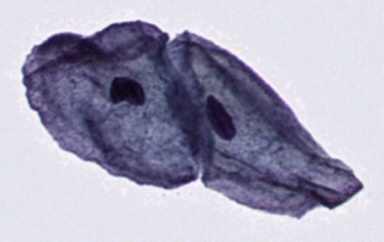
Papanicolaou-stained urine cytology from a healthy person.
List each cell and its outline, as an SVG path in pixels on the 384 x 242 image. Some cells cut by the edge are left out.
Superficial squamous epithelial cell at d="M31 50L22 69L26 101L38 113L61 148L98 164L116 177H126L138 185L177 189L197 179L214 152V136L203 109L204 89L193 72L170 49L168 35L162 30L142 21L115 23L88 37L76 33H56Z"
Superficial squamous epithelial cell at d="M164 47L170 111L182 129L189 153L208 189L217 191L244 207L300 219L318 207H340L360 193L362 183L354 171L325 152L280 95L243 60L190 31L180 33Z"
Cells identified: 2 superficial squamous cells.